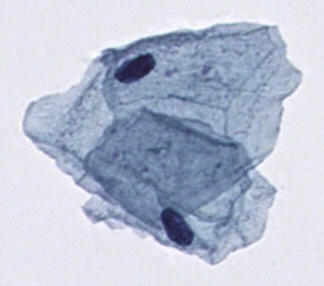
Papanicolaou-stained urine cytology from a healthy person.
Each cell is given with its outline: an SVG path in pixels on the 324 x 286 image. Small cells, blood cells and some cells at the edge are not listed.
1. Superficial squamous epithelial cell: d="M302 75L287 59L284 38L272 25L240 21L218 23L204 29H178L165 35L138 39L102 52L78 85L62 93L40 97L30 103L24 111L22 129L40 151L55 160L62 170L72 175L78 185L88 192L141 211L156 205L195 209L235 186L270 155L280 131L282 105L299 86Z"
2. Superficial squamous epithelial cell: d="M87 155L84 177L94 196L87 200L84 211L90 219L104 221L112 227L126 225L137 233L152 235L160 244L196 255L210 265H218L232 252L257 242L266 228L268 213L276 197L273 185L254 169L252 161L238 144L215 137L192 121L143 109L120 116Z"
Cells identified: 2 superficial squamous cells.